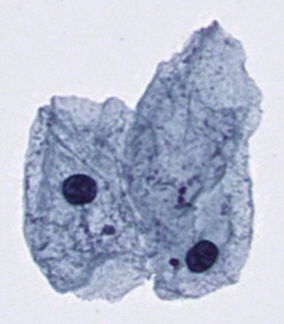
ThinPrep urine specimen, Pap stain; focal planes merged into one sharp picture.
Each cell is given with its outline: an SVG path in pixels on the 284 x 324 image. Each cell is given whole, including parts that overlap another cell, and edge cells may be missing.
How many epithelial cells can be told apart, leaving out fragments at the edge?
2 superficial squamous cells.
Superficial squamous cell at d="M216 22L196 30L175 57L159 64L132 115L122 151V178L140 214L148 262L154 274V291L159 299L166 302L196 300L220 288L234 286L242 275L254 237L248 140L262 120V94L246 71L243 45Z"
Superficial squamous cell at d="M57 96L39 110L30 129V142L24 160V238L32 260L56 291L63 294L72 292L85 300L118 302L147 280L153 250L158 242L156 203L152 192L158 162L156 134L148 122L115 96L102 102L76 96Z"